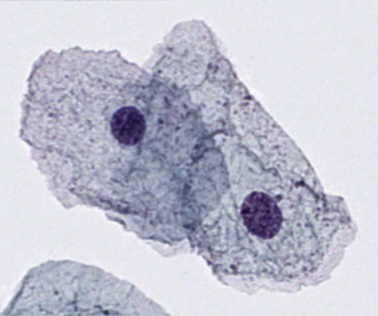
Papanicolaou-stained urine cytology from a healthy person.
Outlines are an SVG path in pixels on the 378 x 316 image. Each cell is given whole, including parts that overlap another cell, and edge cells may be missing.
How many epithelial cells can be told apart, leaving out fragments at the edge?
2 superficial squamous cells.
Superficial squamous cell at d="M41 55L27 81V92L21 105L19 136L30 145L32 158L46 178L53 196L65 208L95 206L144 240L162 244L171 254L187 252L194 232L219 206L229 186V170L223 151L188 93L175 84L152 76L136 64L127 62L115 50L91 52L81 48H69L62 52L50 50Z"
Superficial squamous cell at d="M180 22L151 51L147 78L135 100L145 120V132L139 144L141 164L148 168L155 161L165 160L173 166L177 176L175 190L165 206L166 213L187 234L191 246L201 254L217 280L241 293L255 294L269 290L292 294L301 288L325 282L339 266L346 248L357 235V224L353 221L345 200L323 192L316 172L304 153L237 78L211 28L200 20Z"